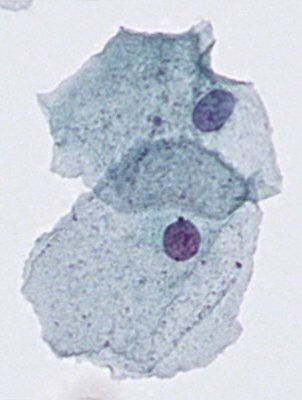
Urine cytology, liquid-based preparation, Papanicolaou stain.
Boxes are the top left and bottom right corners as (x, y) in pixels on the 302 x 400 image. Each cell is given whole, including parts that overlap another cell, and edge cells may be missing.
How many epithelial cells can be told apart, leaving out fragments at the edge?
In this view: 2 superficial squamous cells.
- (37, 22), (283, 220): superficial squamous cell
- (21, 135), (261, 380): superficial squamous cell